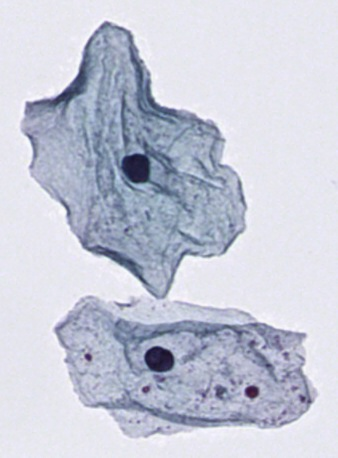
ThinPrep urine specimen, Pap stain; focal planes merged into one sharp picture.
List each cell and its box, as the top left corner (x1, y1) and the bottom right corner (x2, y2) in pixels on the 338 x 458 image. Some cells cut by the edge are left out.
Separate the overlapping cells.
Cells identified: 2 superficial squamous cells.
Superficial squamous cells: x1=21, y1=21, x2=247, y2=299; x1=55, y1=295, x2=317, y2=439